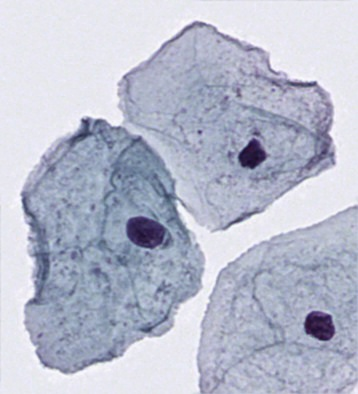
Papanicolaou-stained urine cytology from a healthy person.
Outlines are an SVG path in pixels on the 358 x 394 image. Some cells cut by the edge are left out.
- d="M195 21L169 39L153 57L124 75L117 86V97L127 127L144 137L160 162L157 181L161 187L179 199L197 222L211 231H223L255 213H261L301 182L334 165L337 156L335 145L329 137L333 121V104L324 88L313 81L291 80L285 73L273 69L268 55L261 47L221 34L209 23Z": superficial squamous epithelial cell
- d="M97 117L83 119L73 133L55 141L30 172L21 191V207L29 227L27 252L35 263L34 294L25 305L23 319L40 361L44 366L66 375H73L95 363L119 358L135 341L145 337H161L171 331L178 309L198 293L205 271V255L179 211L174 180L164 161L146 140L120 125Z": superficial squamous epithelial cell
2 superficial squamous cells.